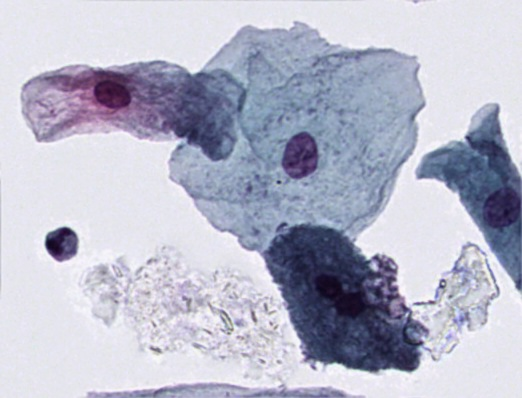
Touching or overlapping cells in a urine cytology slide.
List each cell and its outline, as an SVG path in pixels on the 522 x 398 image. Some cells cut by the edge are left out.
Superficial squamous epithelial cell at d="M245 89L238 80L227 73L205 69L197 75H191L185 67L166 61H144L104 69L87 65H66L61 69L39 73L28 80L21 93L23 119L35 137L43 143L83 133L125 131L138 139L149 141L181 139L207 158L225 161L239 144V118L245 101Z"
Superficial squamous epithelial cell at d="M417 59L392 49H349L329 45L315 29L305 23H295L291 29H259L249 25L238 32L193 78L181 122L183 138L169 159V176L186 190L198 210L215 229L233 233L240 245L249 251H262L277 243L304 245L339 239L351 241L378 218L391 197L403 163L415 151L419 135L417 113L425 107V97L417 75Z"
Superficial squamous epithelial cell at d="M491 101L478 109L463 139L447 143L421 157L415 173L420 179L442 183L458 195L489 249L508 274L519 281L521 177L505 143L499 103Z"
Superficial squamous epithelial cell at d="M273 237L263 251V258L271 279L287 303L291 325L301 339L306 358L321 363H339L351 369L380 373L393 367L405 371L418 368L420 356L411 352L399 324L407 317V305L397 291V267L391 260L382 257L385 270L380 271L370 265L360 248L351 240L321 225L287 227Z"
4 superficial squamous cells.